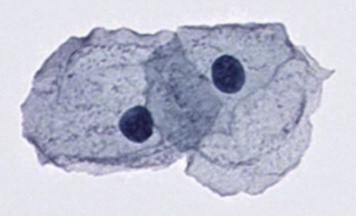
Papanicolaou-stained urine cytology from a healthy person.
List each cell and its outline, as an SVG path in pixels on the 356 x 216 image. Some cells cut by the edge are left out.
Superficial squamous cell at d="M282 23L184 26L162 38L146 62L148 109L157 128L174 148L186 156L184 166L188 176L216 195L263 193L292 172L310 146V118L320 105L322 86L332 71L318 64L303 48L293 44L286 32V26Z"
Superficial squamous cell at d="M32 79V90L22 104V136L35 148L40 163L66 172L105 176L140 168L160 170L178 162L184 154L192 152L200 145L218 118L220 94L212 82L195 67L175 34L168 30L143 34L132 28H95L87 36L65 41L42 64Z"
2 superficial squamous cells.